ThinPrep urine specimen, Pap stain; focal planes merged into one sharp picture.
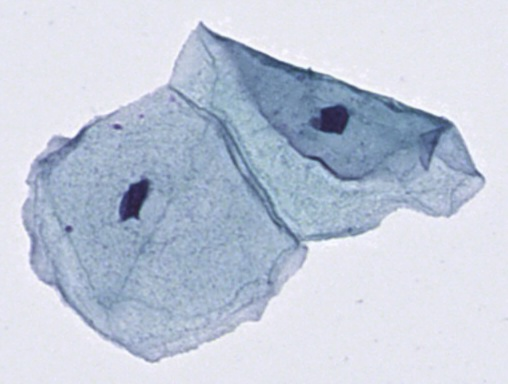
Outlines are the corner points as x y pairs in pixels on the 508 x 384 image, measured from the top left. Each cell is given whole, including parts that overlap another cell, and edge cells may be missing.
Superficial squamous epithelial cell at [178 54 170 87 194 116 217 131 271 216 297 240 313 242 358 236 378 226 398 208 410 208 438 218 451 216 479 191 486 180 475 168 464 140 448 119 411 108 388 96 370 94 322 72 281 62 242 43 224 38 204 24 191 33]
Superficial squamous epithelial cell at [170 84 160 86 120 110 90 120 74 138 54 136 32 163 28 174 30 194 22 208 23 226 32 242 30 264 34 274 44 284 56 288 64 304 74 310 91 329 146 362 158 362 169 356 189 352 204 342 222 337 243 322 255 322 260 319 266 310 266 304 302 266 308 256 305 244 274 209 227 123 212 111 194 104 188 96]
Cells identified: 2 superficial squamous cells.